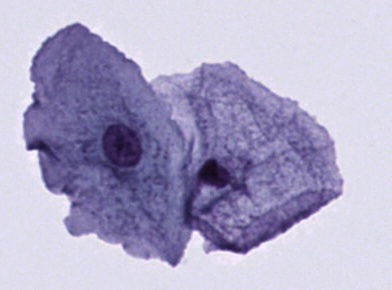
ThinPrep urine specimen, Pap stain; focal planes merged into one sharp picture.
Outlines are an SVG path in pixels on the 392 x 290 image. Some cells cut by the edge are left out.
- d="M160 75L150 84V102L143 111L142 123L157 146L180 164L184 180L182 215L186 225L201 235L206 250L224 249L234 253H246L282 234L342 193L344 184L338 171L331 136L295 101L274 94L250 78L237 64L229 61L205 63L186 75Z": superficial squamous epithelial cell
- d="M70 25L46 41L34 58V97L24 115L25 147L37 153L46 189L70 199L71 209L64 219V225L76 237L94 233L107 243L122 245L128 254L137 259H162L164 263L176 267L180 265L190 241V219L199 190L198 179L192 167L190 137L173 117L168 103L147 83L140 67L132 59L82 25Z": superficial squamous epithelial cell
In this view: 2 superficial squamous cells.